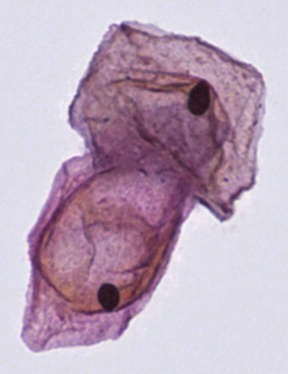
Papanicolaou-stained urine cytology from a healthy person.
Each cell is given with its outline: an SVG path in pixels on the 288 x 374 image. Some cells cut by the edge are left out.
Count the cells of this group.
Cells identified: 2 superficial squamous cells.
- d="M110 25L91 58L68 108L70 127L82 135L89 155L98 169L144 173L194 198L211 210L219 220L232 219L237 198L254 187L258 176L256 147L262 134L266 113L264 78L256 67L234 59L226 51L200 37L169 33L141 21H120Z": superficial squamous epithelial cell
- d="M173 138L163 137L132 119H125L113 132L90 147L88 153L68 158L59 167L39 219L26 237L32 269L20 337L30 351L41 353L52 349L86 347L103 341H115L123 335L133 317L148 305L167 271L183 221L200 202L199 180L181 159Z": superficial squamous epithelial cell